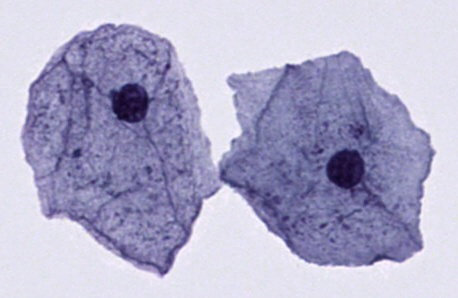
ThinPrep urine specimen, Pap stain; focal planes merged into one sharp picture.
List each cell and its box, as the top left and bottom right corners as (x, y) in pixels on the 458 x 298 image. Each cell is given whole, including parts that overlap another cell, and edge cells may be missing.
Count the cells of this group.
Cells identified: 2 superficial squamous cells.
- (218, 51), (435, 267): superficial squamous epithelial cell
- (21, 25), (221, 277): superficial squamous epithelial cell